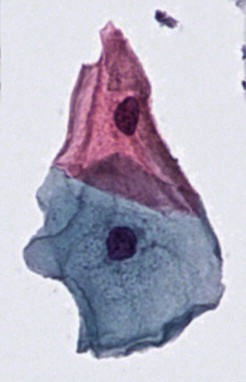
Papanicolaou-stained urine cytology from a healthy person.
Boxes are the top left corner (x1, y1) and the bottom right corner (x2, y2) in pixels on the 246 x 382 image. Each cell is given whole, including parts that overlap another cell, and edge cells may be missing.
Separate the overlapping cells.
Cells identified: 2 superficial squamous cells.
Superficial squamous cells: x1=52, y1=22, x2=203, y2=217; x1=23, y1=153, x2=225, y2=359